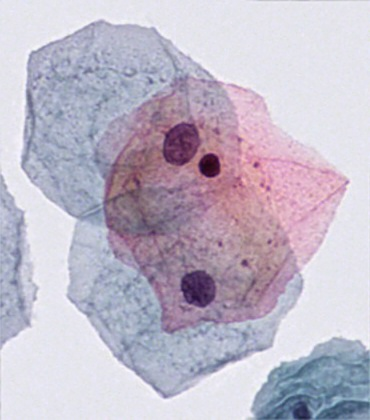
Urine cytology, liquid-based preparation, Papanicolaou stain.
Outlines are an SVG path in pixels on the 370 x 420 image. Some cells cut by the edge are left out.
1. Superficial squamous epithelial cell: d="M30 55L27 63V113L21 166L31 182L50 201L59 204L71 216H98L108 227L125 238H138L155 232H180L212 201L237 183L239 118L229 93L207 71L153 29L134 24L95 22L63 40L45 45Z"
2. Superficial squamous epithelial cell: d="M191 72L173 88L139 104L114 123L101 142V172L105 194L96 216L108 230L116 252L154 279L171 299L183 302L221 322L260 318L275 308L280 295L322 244L325 232L349 188V181L312 147L299 143L277 128L269 116L265 100L257 93L234 84H217L206 72Z"
3. Superficial squamous epithelial cell: d="M236 188L212 195L163 188H136L115 192L106 198L100 213L79 220L75 226L67 254L68 298L77 310L89 318L115 358L164 398H171L192 387L205 376L231 362L245 359L255 352L269 350L275 342L282 318L295 306L303 289L299 262L277 214L259 198Z"
3 superficial squamous cells.